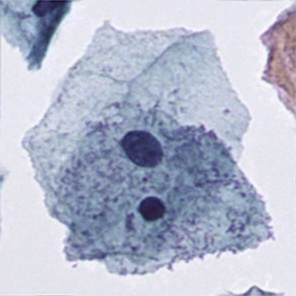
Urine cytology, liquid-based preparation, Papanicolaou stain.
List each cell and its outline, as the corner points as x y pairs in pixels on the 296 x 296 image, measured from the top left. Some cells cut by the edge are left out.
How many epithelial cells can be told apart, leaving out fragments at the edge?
In this view: 2 superficial squamous cells.
Superficial squamous cell at [108 22 99 28 85 56 64 73 55 89 51 107 25 133 25 155 35 166 36 184 46 199 49 216 53 220 65 225 70 233 87 243 102 259 114 260 130 256 143 265 158 253 170 235 198 223 209 205 218 198 222 184 242 156 241 140 250 126 251 116 226 79 213 41 207 33 191 34 182 30 124 33]
Superficial squamous cell at [60 167 58 214 70 225 63 249 73 259 91 263 103 262 111 276 141 276 181 259 194 260 216 252 237 253 263 244 272 236 266 197 257 191 222 140 203 125 183 125 169 113 143 109 139 99 133 94 114 95 87 122 83 134]